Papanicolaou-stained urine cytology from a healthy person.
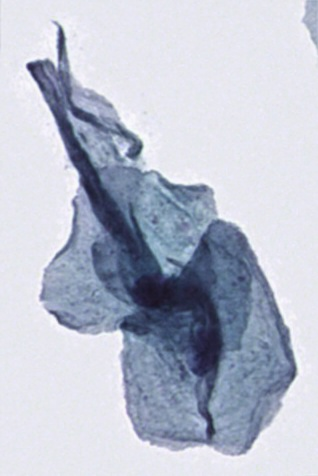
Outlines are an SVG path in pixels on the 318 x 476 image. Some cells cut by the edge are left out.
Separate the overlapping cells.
2 superficial squamous cells.
1. Superficial squamous cell: d="M88 168L80 176L78 193L73 201L74 230L65 249L45 273L43 302L53 322L60 330L74 335H105L124 331L141 337H151L160 340L172 350H184L203 358L230 360L241 355L243 337L248 330L253 308V269L249 258L231 242L223 228L217 208L216 189L213 186L177 187L152 170L133 172L122 166Z"
2. Superficial squamous cell: d="M216 220L204 234L198 250L184 271L174 278H159L152 299L129 314L121 324L123 395L127 416L137 436L143 441L167 450L210 446L221 454L241 456L252 446L260 431L279 414L283 396L297 376V364L291 347L289 328L281 317L272 288L261 272L249 242L237 226L227 220Z"